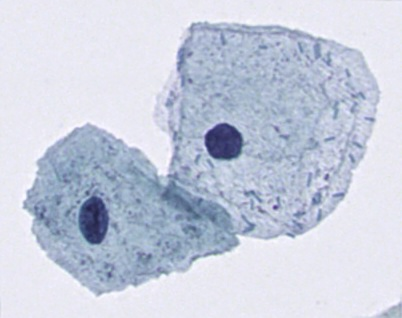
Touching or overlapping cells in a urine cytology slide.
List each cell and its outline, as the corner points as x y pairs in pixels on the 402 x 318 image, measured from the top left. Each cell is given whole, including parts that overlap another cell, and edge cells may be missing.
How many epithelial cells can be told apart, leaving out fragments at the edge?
In this view: 2 superficial squamous cells.
- [190 26 177 52 177 73 158 95 153 112 154 121 171 139 169 180 165 184 168 198 193 218 224 227 243 237 274 239 279 235 300 235 314 228 333 213 345 198 353 179 353 171 364 157 367 141 373 133 379 88 363 56 351 47 280 25 197 23]: superficial squamous cell
- [24 202 26 211 33 215 33 235 43 251 57 265 97 295 142 285 168 273 187 271 195 259 232 251 237 246 237 235 231 227 226 210 209 199 202 199 190 193 183 186 163 180 146 154 135 147 127 146 97 125 81 125 49 147 39 160 37 177]: superficial squamous cell